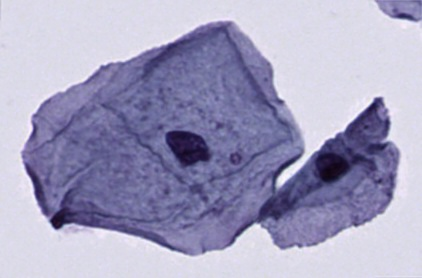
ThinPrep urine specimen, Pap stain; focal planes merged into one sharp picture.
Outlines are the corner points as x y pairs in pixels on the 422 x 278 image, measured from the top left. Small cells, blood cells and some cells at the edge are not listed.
- [236 24 231 21 207 23 169 45 155 47 129 61 103 65 86 82 49 97 31 118 32 133 23 147 21 157 33 182 39 207 52 226 57 229 69 225 115 229 143 237 161 247 186 255 202 255 207 251 229 247 245 229 262 219 277 196 277 179 285 167 302 158 305 153 305 141 293 113 276 93 270 63]: superficial squamous cell
- [383 100 373 102 346 132 324 142 307 163 266 200 259 213 259 221 277 247 292 249 318 245 347 229 361 227 387 210 397 187 399 150 387 138 389 113]: superficial squamous cell
In this view: 2 superficial squamous cells.